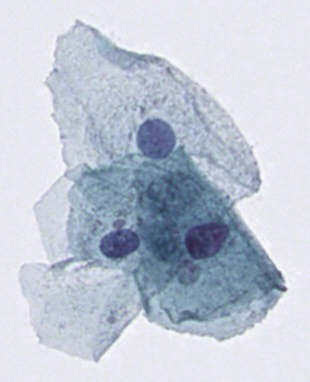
Urine cytology, liquid-based preparation, Papanicolaou stain.
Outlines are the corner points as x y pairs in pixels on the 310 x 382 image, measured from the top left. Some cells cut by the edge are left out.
1. Superficial squamous cell: [60 36 55 44 55 65 47 77 47 87 53 95 53 117 61 132 63 161 72 181 87 203 101 209 107 208 127 191 133 191 148 225 186 229 219 217 231 205 247 199 259 190 261 173 252 149 226 110 185 73 161 57 119 49 83 21 77 21]
2. Superficial squamous cell: [150 161 135 165 114 163 101 167 72 167 54 182 34 205 33 213 38 221 47 261 46 263 23 265 19 271 19 283 29 301 31 325 39 340 48 347 89 361 101 359 125 327 141 315 148 301 172 279 181 254 179 227 173 211 179 192 175 183 162 175]
3. Superficial squamous cell: [141 161 131 170 139 194 139 232 143 242 143 256 133 270 133 277 141 292 146 317 151 323 165 329 220 341 235 338 262 321 282 298 287 285 282 273 265 253 232 202 187 155 171 155 158 161]
In this view: 3 superficial squamous cells.